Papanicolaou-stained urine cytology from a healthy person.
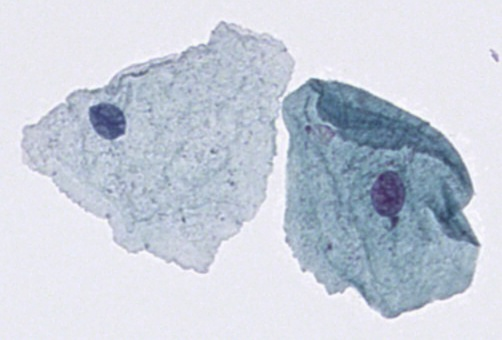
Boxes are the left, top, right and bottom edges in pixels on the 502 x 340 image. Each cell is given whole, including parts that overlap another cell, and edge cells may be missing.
Superficial squamous cells: left=21, top=22, right=293, bottom=274; left=283, top=80, right=481, bottom=318
Cells identified: 2 superficial squamous cells.